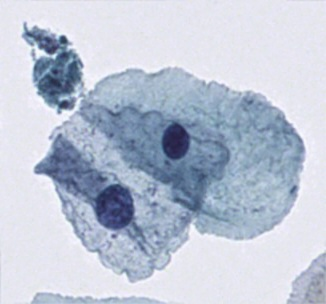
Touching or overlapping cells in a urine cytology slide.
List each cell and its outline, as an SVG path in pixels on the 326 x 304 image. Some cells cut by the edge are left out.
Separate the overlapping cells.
2 superficial squamous cells.
1. Superficial squamous cell: d="M81 102L79 112L82 117L113 142L128 165L168 187L173 198L192 212L196 230L203 234L232 240H250L278 225L294 206L299 194L305 145L282 112L257 92H236L217 82L197 79L181 68H165L154 74L131 68L103 79Z"
2. Superficial squamous cell: d="M90 94L83 99L76 115L53 130L50 150L36 165L35 171L53 180L63 212L81 242L88 249L97 252L108 269L127 276L131 282H143L157 270L165 268L176 250L189 238L191 223L199 212L207 190L222 172L227 160V147L215 132H195L156 108L139 104H123L113 108Z"